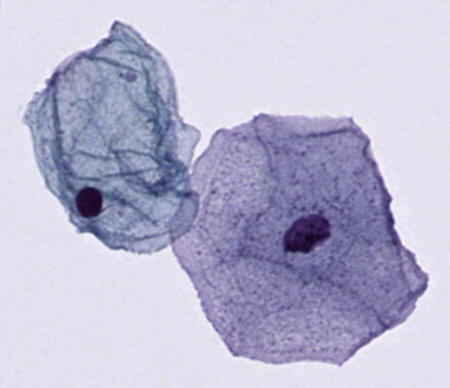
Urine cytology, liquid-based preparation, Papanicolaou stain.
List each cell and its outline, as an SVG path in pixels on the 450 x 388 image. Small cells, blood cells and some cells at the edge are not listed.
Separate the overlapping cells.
2 superficial squamous cells.
- d="M115 22L106 38L95 48L71 54L55 68L47 86L35 94L26 106L23 122L31 132L35 160L46 186L67 208L71 224L82 232H89L109 249L126 250L135 254H154L181 236L195 220L199 198L191 180V162L201 136L198 130L183 121L179 114L177 88L167 60L158 50L147 44L136 29L125 22Z": superficial squamous epithelial cell
- d="M217 130L207 150L193 165L189 188L171 219V246L178 262L195 286L202 312L223 338L231 354L266 364L314 360L339 366L361 347L409 316L417 298L426 290L429 279L412 252L402 246L397 236L391 213V197L371 152V142L351 118L261 114L243 126Z": superficial squamous epithelial cell